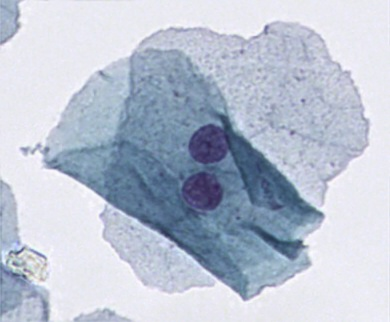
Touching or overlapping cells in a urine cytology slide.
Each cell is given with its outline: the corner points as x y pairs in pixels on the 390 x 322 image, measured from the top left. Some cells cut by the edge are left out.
1. Superficial squamous cell: [309 27 272 19 258 33 242 41 185 26 158 29 144 37 133 49 129 70 130 90 123 105 122 122 107 171 104 206 97 220 105 229 104 241 107 247 121 256 129 271 156 294 178 295 216 281 219 285 231 274 255 267 319 213 326 199 327 182 336 179 354 164 365 150 369 121 361 104 359 88 351 74 341 70 340 64 331 59 325 43]
2. Superficial squamous cell: [114 58 93 76 82 91 71 97 47 132 41 152 42 167 56 175 81 180 111 207 135 218 168 239 201 265 237 301 249 303 262 290 275 289 311 267 311 258 306 249 307 238 311 232 327 222 326 215 273 168 261 148 240 134 236 126 232 99 213 83 208 70 190 56 172 48 145 48]
Cells identified: 2 superficial squamous cells.